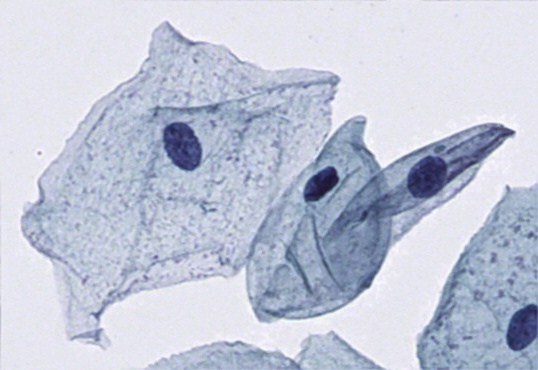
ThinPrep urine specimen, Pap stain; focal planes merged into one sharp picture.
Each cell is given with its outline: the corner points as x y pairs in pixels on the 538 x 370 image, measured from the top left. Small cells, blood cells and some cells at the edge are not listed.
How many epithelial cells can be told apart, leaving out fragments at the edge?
In this view: 4 superficial squamous cells.
Superficial squamous epithelial cell at [340 77 308 70 261 71 219 46 191 41 178 29 166 24 159 26 151 41 149 57 132 79 110 91 83 120 65 143 59 156 41 174 37 201 27 202 21 210 20 231 24 241 51 265 61 321 69 340 73 344 93 346 106 351 110 343 100 329 100 321 112 306 131 295 166 290 211 276 232 278 242 271 250 254 259 245 268 249 274 248 280 236 285 208 293 191 327 146 331 107 342 83]
Superficial squamous epithelial cell at [515 133 503 124 465 130 434 146 402 156 382 169 333 232 324 239 331 257 331 266 323 276 323 283 329 287 330 297 336 301 355 299 369 288 392 245 435 207 472 184 478 177 483 162 507 144]
Superficial squamous epithelial cell at [363 115 351 118 329 137 300 183 282 194 259 223 251 245 245 285 253 312 261 323 274 323 279 319 310 319 341 309 371 285 391 245 391 187 383 176 376 156 365 144 367 119]
Superficial squamous epithelial cell at [534 188 508 189 454 265 443 287 436 313 417 341 417 359 421 366 429 369 531 368 536 365 537 193]